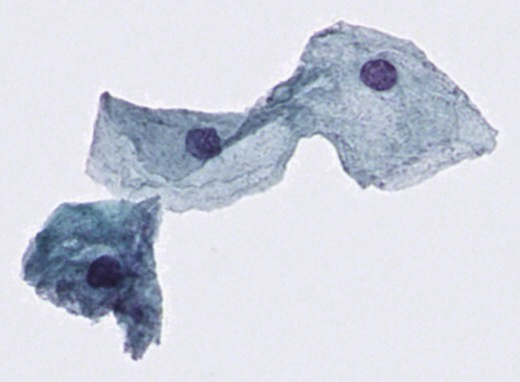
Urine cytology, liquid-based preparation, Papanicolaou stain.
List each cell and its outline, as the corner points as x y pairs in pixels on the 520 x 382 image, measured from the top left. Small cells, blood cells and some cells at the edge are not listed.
Superficial squamous epithelial cell at [276 90 289 103 288 122 296 135 322 135 328 139 338 153 342 169 361 187 375 187 385 191 414 187 452 165 488 155 496 149 498 142 495 129 468 95 430 63 412 41 344 21 313 34 302 51 297 70]
Superficial squamous epithelial cell at [316 129 310 121 299 115 289 97 279 89 260 99 245 113 147 109 103 93 98 104 94 134 86 160 86 173 110 194 134 203 158 201 174 213 193 209 212 211 232 204 245 195 260 193 280 183 298 141 314 134]
Superficial squamous epithelial cell at [62 203 53 210 37 236 30 241 22 258 22 278 36 289 40 299 74 315 90 319 102 319 113 315 124 333 124 349 127 355 138 361 159 340 162 332 162 289 158 283 154 245 164 213 160 201 153 197 136 203 120 199 94 203]
In this view: 3 superficial squamous cells.